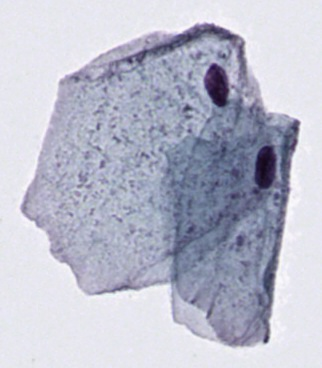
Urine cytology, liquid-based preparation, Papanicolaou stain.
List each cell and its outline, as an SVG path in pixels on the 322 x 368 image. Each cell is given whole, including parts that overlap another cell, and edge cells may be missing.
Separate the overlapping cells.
2 superficial squamous cells.
- d="M241 36L206 22L172 34L151 32L97 56L81 70L60 81L57 102L43 138L36 173L23 198L21 212L47 234L52 254L72 269L79 288L85 293L106 294L121 290H138L172 282L180 272L206 261L252 211L265 169L263 151L269 143V112L261 100L256 78L247 64V48Z": superficial squamous cell
- d="M262 108H245L218 116L207 124L199 136L175 147L167 160V170L159 197L173 238V319L200 338L215 340L231 348H254L265 344L271 336L275 278L281 260L285 217L291 194V158L301 128L295 119L285 114L269 113Z": superficial squamous cell